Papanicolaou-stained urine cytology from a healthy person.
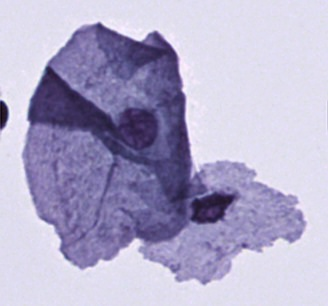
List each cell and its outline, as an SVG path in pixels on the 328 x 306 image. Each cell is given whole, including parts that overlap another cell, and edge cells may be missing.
1. Superficial squamous cell: d="M164 34L154 33L133 40L113 29L94 24L84 26L52 61L31 100L26 116L22 176L37 207L38 216L58 235L64 259L72 267H96L114 257L115 261L125 247L134 241H175L188 227L193 214V190L183 138L186 100L177 59Z"
2. Superficial squamous cell: d="M298 199L290 193L278 192L261 183L250 167L232 161H217L204 165L190 175L158 172L154 183L146 189L141 206L134 212L136 237L141 240L140 253L142 257L166 266L172 277L180 283H214L227 275L234 257L240 252L264 251L281 239L296 241L302 237L306 221Z"
Cells identified: 2 superficial squamous cells.